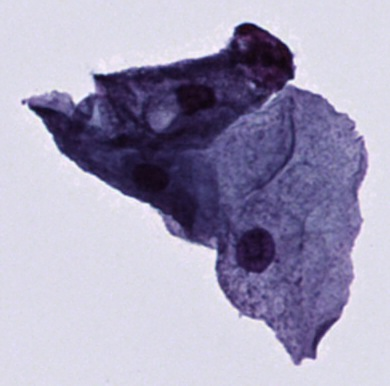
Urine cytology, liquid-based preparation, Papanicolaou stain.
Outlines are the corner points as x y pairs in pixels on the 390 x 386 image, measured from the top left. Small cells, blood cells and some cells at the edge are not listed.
1. Superficial squamous cell: [289 48 254 24 242 23 234 31 231 43 217 54 185 59 168 65 133 67 116 73 99 73 93 76 93 82 105 105 112 143 124 151 142 155 153 155 159 151 205 148 231 123 264 106 290 82 295 65]
2. Superficial squamous cell: [26 100 32 112 42 119 60 151 73 159 80 168 91 175 97 175 107 185 129 197 153 205 161 215 167 231 173 236 205 247 218 246 227 231 229 217 217 169 203 145 191 145 173 135 153 133 120 97 97 93 76 103 64 93 47 93]
3. Superficial squamous cell: [287 87 265 106 249 109 223 123 219 129 197 134 176 130 166 135 152 136 141 143 139 152 143 157 177 155 183 159 201 184 198 227 208 244 217 250 215 270 219 286 236 310 247 317 266 322 291 359 296 363 304 363 315 359 322 337 336 324 349 299 355 275 351 251 361 229 357 191 367 173 369 159 365 141 353 121 333 109 327 100 316 93]
3 superficial squamous cells.